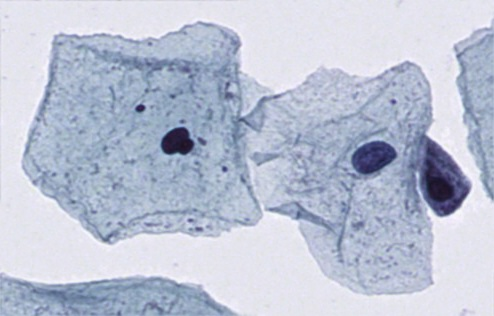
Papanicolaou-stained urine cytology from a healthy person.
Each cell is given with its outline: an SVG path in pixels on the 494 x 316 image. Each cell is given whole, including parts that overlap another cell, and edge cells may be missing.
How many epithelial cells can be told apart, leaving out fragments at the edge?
Cells identified: 3 superficial squamous cells.
- d="M233 31L209 22H192L163 38L129 40L107 34H59L54 37L49 58V80L29 128L23 155V169L29 180L62 209L77 218L94 237L108 245L135 234H187L195 238H213L239 226L256 224L261 218V206L251 183L247 141L250 133L263 122L261 108L269 93L242 72L239 59L241 42Z": superficial squamous cell
- d="M413 62H402L369 78L349 76L334 68L315 70L301 86L292 91L263 98L240 123L241 145L249 162V185L258 202L268 212L283 214L295 220L313 258L326 277L365 296L419 292L430 287L433 282V229L417 182V173L427 149V130L433 122V106L427 78L422 69Z": superficial squamous cell
- d="M425 137L415 148L417 168L421 174V190L429 206L439 216H451L471 193L473 182L440 145Z": superficial squamous cell